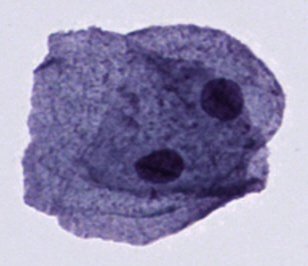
ThinPrep urine specimen, Pap stain; focal planes merged into one sharp picture.
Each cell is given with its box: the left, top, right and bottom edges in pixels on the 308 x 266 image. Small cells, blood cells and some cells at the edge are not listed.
1. Superficial squamous cell: left=77, top=25, right=285, bottom=198
2. Superficial squamous cell: left=22, top=27, right=270, bottom=247
2 superficial squamous cells.